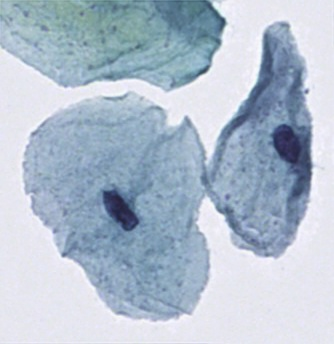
Papanicolaou-stained urine cytology from a healthy person.
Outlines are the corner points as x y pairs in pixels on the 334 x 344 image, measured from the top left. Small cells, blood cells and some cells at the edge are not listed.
- [281 20 267 27 263 33 259 80 237 114 220 133 203 178 205 189 215 208 223 214 230 226 232 244 265 258 281 256 296 240 299 224 309 205 313 174 313 120 307 108 307 66 295 44 291 27]: superficial squamous cell
- [85 99 75 106 56 112 29 136 23 155 23 182 31 198 31 209 41 222 52 229 60 254 77 262 87 272 101 300 115 314 157 322 185 316 197 308 209 280 209 249 197 223 207 192 207 154 199 133 190 119 170 125 166 111 137 93]: superficial squamous cell
Cells identified: 2 superficial squamous cells.